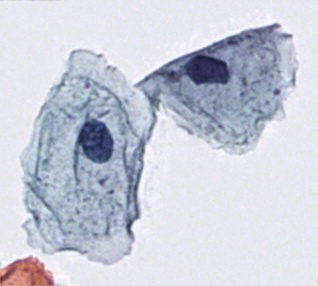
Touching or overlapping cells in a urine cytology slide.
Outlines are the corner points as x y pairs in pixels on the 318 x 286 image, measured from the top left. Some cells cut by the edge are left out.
1. Superficial squamous epithelial cell: [293 39 278 25 246 29 207 48 175 59 147 75 137 87 140 94 155 107 162 107 171 113 175 123 211 147 233 155 245 155 255 149 266 124 283 117 285 99 295 89 297 59]
2. Superficial squamous epithelial cell: [76 49 67 61 62 78 52 87 35 119 32 139 21 155 21 167 25 177 23 205 29 213 29 219 23 223 23 233 29 247 41 255 51 255 57 251 77 251 97 264 115 265 133 248 133 225 141 211 137 187 143 171 145 145 157 123 159 105 155 99 128 82 101 53]
In this view: 2 superficial squamous cells.